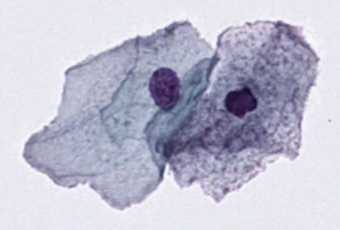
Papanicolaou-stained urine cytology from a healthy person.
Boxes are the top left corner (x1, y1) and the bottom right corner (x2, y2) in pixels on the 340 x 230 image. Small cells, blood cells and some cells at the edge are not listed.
Superficial squamous cells: x1=168, y1=20, x2=321, y2=200; x1=22, y1=20, x2=216, y2=209
Cells identified: 2 superficial squamous cells.